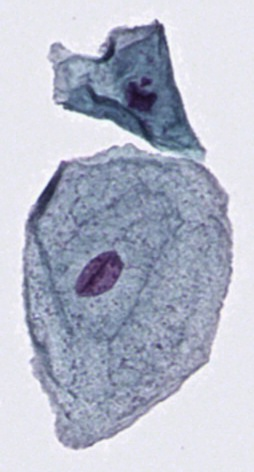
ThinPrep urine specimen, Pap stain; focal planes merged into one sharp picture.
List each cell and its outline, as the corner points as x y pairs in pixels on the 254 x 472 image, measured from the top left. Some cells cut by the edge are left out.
1. Superficial squamous cell: [51 44 48 60 55 69 52 96 56 104 79 113 110 119 161 152 199 162 206 160 206 150 189 122 180 97 166 32 161 22 148 22 134 28 115 27 96 51 70 50 58 41]
2. Superficial squamous cell: [198 162 145 152 131 144 65 160 57 166 52 180 27 216 23 248 23 304 27 330 35 350 31 368 54 412 55 434 60 442 69 448 87 448 127 429 155 405 177 392 183 382 209 360 213 338 219 326 221 306 233 273 233 227 227 214 227 192 221 188 216 177]
2 superficial squamous cells.